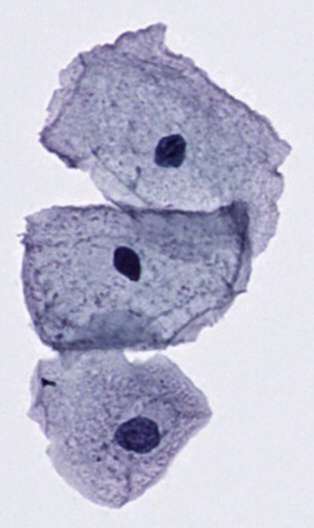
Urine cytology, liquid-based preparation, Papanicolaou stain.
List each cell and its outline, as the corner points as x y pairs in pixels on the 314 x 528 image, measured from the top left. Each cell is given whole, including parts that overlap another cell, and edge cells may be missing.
1. Superficial squamous epithelial cell: [76 56 60 74 59 88 47 106 47 122 39 135 44 147 67 167 88 171 104 197 130 212 152 245 171 258 189 264 212 264 225 252 236 251 250 260 264 251 273 238 279 220 277 200 285 185 279 168 291 152 291 146 277 136 271 122 263 114 251 110 213 84 207 74 189 58 166 47 167 28 162 22 143 30 120 35 115 44 102 44]
2. Superficial squamous epithelial cell: [25 221 21 264 25 306 31 314 33 328 39 338 65 356 112 348 147 352 192 342 204 328 222 319 233 298 247 288 251 275 251 261 255 256 255 245 247 225 247 213 240 206 229 206 216 212 189 212 180 208 152 206 138 208 120 204 53 206 30 214]
3. Superficial squamous epithelial cell: [121 310 99 314 83 335 58 348 55 357 39 361 31 380 31 404 27 412 48 439 49 458 63 480 90 501 109 508 121 508 163 478 175 456 211 418 211 406 204 394 168 357 157 354 137 362 127 360 122 351 126 346 123 333 137 317]
In this view: 3 superficial squamous cells.